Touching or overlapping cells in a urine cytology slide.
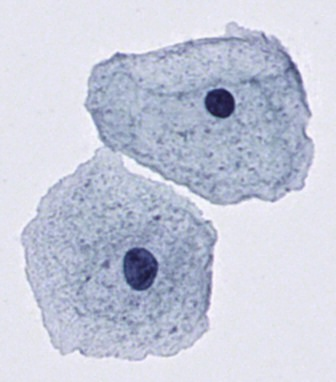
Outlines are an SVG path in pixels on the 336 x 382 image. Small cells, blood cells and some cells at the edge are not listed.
- d="M93 68L88 78L85 109L92 115L101 142L118 153L217 205H235L248 199L273 203L304 187L314 158L313 142L306 135L310 109L302 77L276 38L262 31L244 29L236 23H229L220 37L190 39L150 53H114L111 58Z": superficial squamous epithelial cell
- d="M102 147L73 173L51 186L41 198L35 217L24 227L20 239L26 257V279L42 311L43 323L55 349L63 355L80 351L88 357H115L127 361H142L150 355L170 357L195 344L210 328L208 308L212 295V267L218 229L214 223L205 220L193 202L160 181L132 173L118 152L110 147Z": superficial squamous epithelial cell
Cells identified: 2 superficial squamous cells.